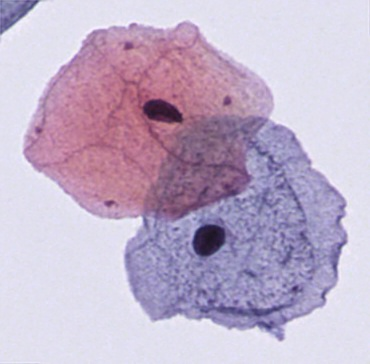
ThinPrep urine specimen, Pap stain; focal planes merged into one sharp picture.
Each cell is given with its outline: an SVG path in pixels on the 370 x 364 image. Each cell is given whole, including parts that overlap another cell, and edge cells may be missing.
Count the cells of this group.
In this view: 2 superficial squamous cells.
- d="M193 22H183L167 30L140 24L95 30L84 39L79 52L52 77L41 94L23 136V154L36 171L57 183L79 206L91 214L115 220H131L141 216L176 220L213 202L233 196L249 184L247 153L259 130L271 118L275 106L272 92L255 72L213 48Z": superficial squamous epithelial cell
- d="M193 120L182 128L158 178L148 192L143 224L128 240L123 250L130 290L145 314L152 320L183 315L191 320H212L234 330L259 328L281 338L287 323L325 306L329 290L339 281V256L347 243V231L343 226L347 202L343 194L313 168L310 158L285 125L258 116H209Z": superficial squamous epithelial cell